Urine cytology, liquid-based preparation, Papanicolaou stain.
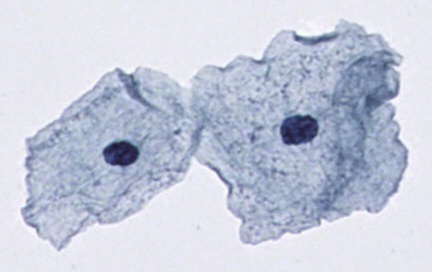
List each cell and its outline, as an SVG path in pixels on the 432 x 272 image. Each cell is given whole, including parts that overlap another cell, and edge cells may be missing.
Superficial squamous epithelial cell at d="M382 37L370 34L355 23L345 20L334 31L316 36H300L292 30H284L275 36L261 60L250 56H238L222 68L204 66L197 71L190 82V121L194 128V154L200 162L214 170L227 186L226 204L242 222L238 236L244 243L260 244L276 240L284 234L303 232L324 220H337L360 210L380 212L397 190L408 162V150L399 138L400 127L392 101L400 89V77L396 66L402 58L389 49Z"
Superficial squamous epithelial cell at d="M171 77L145 67L137 68L132 73L120 68L110 71L92 90L71 103L60 118L28 139L24 162L28 196L22 208V218L37 235L62 250L74 236L92 224L120 222L141 210L156 194L186 178L200 142V121L190 96Z"
2 superficial squamous cells.